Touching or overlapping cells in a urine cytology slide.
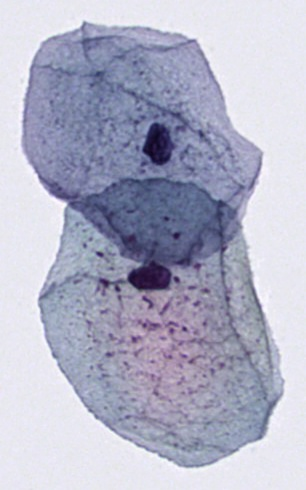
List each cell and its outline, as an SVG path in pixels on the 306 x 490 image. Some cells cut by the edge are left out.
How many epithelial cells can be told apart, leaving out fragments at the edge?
2 superficial squamous cells.
Superficial squamous cell at d="M39 47L31 64L23 111L21 146L25 157L48 192L57 199L70 201L99 233L139 263H160L178 267L202 261L241 235L243 211L255 189L263 155L254 144L239 135L230 123L221 87L213 77L198 42L184 35L162 33L147 27H105L95 23H84L78 31L56 35Z"
Superficial squamous cell at d="M123 179L99 193L83 195L71 202L65 211L59 251L47 273L38 300L45 337L57 365L85 407L99 421L122 438L175 464L202 467L229 456L241 446L260 439L267 433L269 418L285 391L279 371V349L273 341L253 286L240 213L212 200L201 187L163 177Z"